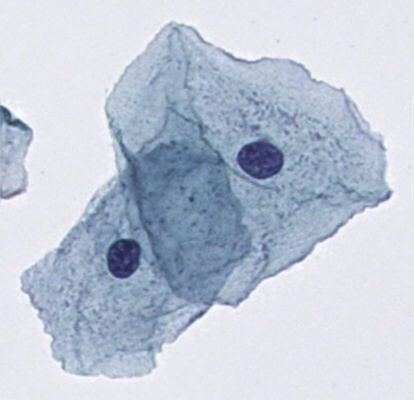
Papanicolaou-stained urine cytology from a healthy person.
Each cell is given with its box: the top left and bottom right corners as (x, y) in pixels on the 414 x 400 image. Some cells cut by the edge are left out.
Superficial squamous cells: (105, 22), (391, 306); (21, 140), (249, 378)
In this view: 2 superficial squamous cells.